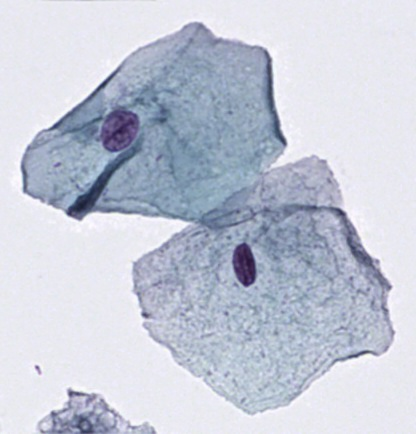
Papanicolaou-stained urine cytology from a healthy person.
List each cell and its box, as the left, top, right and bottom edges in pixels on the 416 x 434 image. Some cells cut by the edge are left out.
Superficial squamous cell at left=20, top=23, right=286, bottom=229
Superficial squamous cell at left=132, top=157, right=394, bottom=415
In this view: 2 superficial squamous cells.